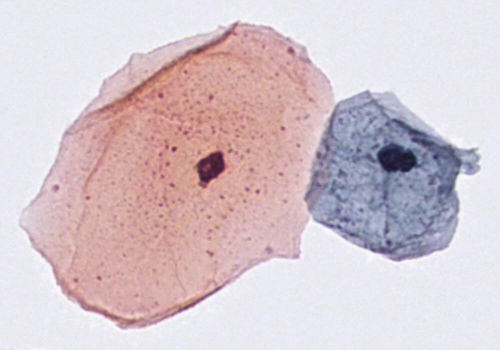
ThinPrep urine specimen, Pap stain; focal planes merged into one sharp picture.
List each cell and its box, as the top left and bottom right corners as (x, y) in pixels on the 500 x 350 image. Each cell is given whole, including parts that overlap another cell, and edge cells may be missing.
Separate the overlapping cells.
2 superficial squamous cells.
- (21, 22), (342, 331): superficial squamous cell
- (306, 90), (482, 260): superficial squamous cell